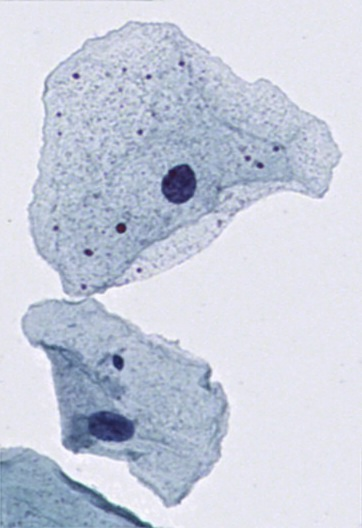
Touching or overlapping cells in a urine cytology slide.
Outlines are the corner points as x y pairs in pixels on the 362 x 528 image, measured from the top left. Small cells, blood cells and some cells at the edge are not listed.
Superficial squamous epithelial cell at [327 124 297 108 271 82 242 81 219 58 191 41 170 22 128 22 104 36 87 40 73 56 47 76 43 89 43 148 39 158 38 180 33 187 33 199 27 211 37 252 58 272 65 294 73 300 82 300 113 286 139 282 159 275 209 246 240 211 259 199 279 192 296 192 313 198 324 197 330 186 331 174 341 160 341 150]
Superficial squamous epithelial cell at [30 307 23 316 21 326 28 341 50 358 51 375 59 406 61 441 64 446 77 454 97 454 122 460 128 465 129 472 157 494 165 506 178 505 191 492 196 482 208 475 221 457 222 440 229 426 227 396 222 387 213 380 211 366 183 350 175 341 159 334 147 334 125 318 115 316 97 300 41 300]
Cells identified: 2 superficial squamous cells.